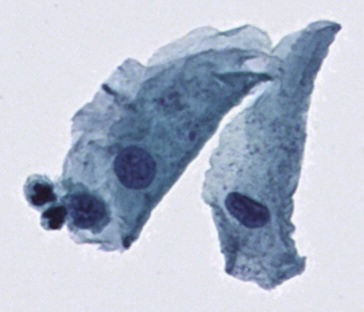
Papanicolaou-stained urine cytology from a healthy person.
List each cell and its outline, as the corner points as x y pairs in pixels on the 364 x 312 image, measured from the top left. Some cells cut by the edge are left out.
Superficial squamous epithelial cell at [263 28 243 25 220 32 213 27 197 27 164 42 144 61 131 58 123 60 102 81 71 120 70 144 53 185 55 205 62 213 66 234 71 242 96 244 100 252 113 252 133 246 172 185 213 138 220 122 242 101 275 81 287 69 287 64 277 54]
Superficial squamous epithelial cell at [333 20 314 22 301 31 288 35 277 46 274 52 276 77 256 100 229 121 221 132 218 144 211 154 210 166 202 186 202 199 212 212 226 274 254 282 267 290 299 275 306 268 306 262 294 246 294 194 300 181 304 160 306 120 314 78 339 29]
Cells identified: 2 superficial squamous cells.